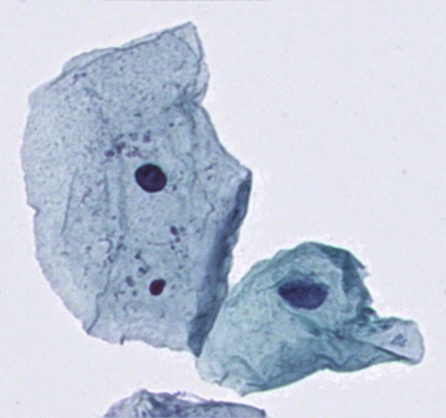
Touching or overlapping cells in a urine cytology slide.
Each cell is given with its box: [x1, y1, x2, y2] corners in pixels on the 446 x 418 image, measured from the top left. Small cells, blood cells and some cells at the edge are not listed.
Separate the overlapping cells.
In this view: 2 superficial squamous cells.
Superficial squamous cells: [21, 23, 253, 353]; [189, 241, 425, 395]